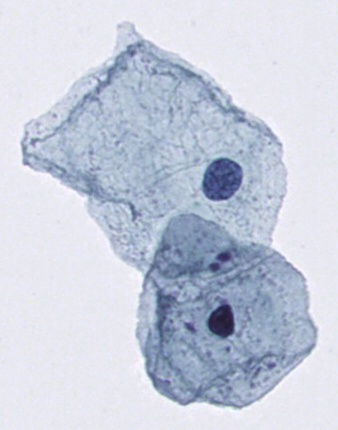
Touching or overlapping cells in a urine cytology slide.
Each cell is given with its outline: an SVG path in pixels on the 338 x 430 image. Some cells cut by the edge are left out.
- d="M123 21L117 29V47L113 57L101 66L87 71L59 103L25 126L21 139L23 163L32 169L51 174L85 196L88 212L109 237L115 253L130 266L170 279L199 273L229 275L271 249V237L287 192L283 147L273 131L259 117L237 107L212 76L189 65L185 59L161 50L141 37L132 23Z": superficial squamous epithelial cell
- d="M184 213L171 219L163 230L139 293L135 335L145 358V369L153 387L175 403H208L243 409L270 392L315 348L317 326L309 311L307 281L301 272L271 247L237 241L217 221L196 213Z": superficial squamous epithelial cell
In this view: 2 superficial squamous cells.